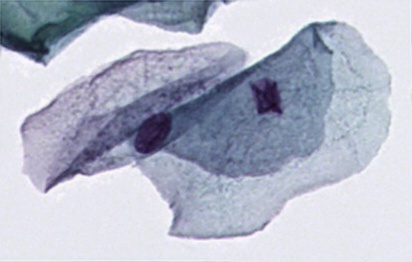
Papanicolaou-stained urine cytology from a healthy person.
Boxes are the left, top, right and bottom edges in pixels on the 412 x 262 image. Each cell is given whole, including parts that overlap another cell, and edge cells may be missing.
Superficial squamous cells: left=20, top=43, right=250, bottom=191; left=133, top=21, right=392, bottom=239
Cells identified: 2 superficial squamous cells.